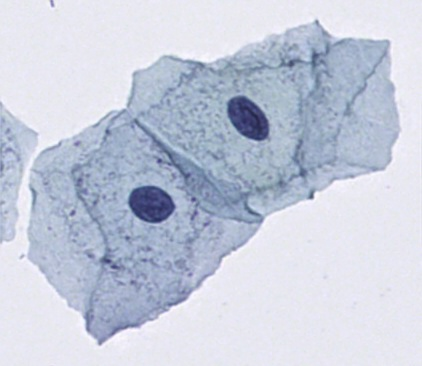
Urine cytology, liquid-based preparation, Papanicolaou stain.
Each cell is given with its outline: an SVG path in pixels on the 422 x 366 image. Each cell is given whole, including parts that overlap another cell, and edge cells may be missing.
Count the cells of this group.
In this view: 2 superficial squamous cells.
- d="M389 42L383 39L333 41L322 26L310 23L279 35L267 36L231 57L212 63L187 61L167 55L157 59L151 67L134 72L127 114L136 128L151 139L197 203L219 217L261 222L279 209L311 198L337 179L355 178L382 171L388 166L393 143L399 134L395 91L389 75Z": superficial squamous cell
- d="M125 109L110 112L81 134L42 151L29 174V258L62 298L84 317L88 333L98 343H105L119 331L141 326L160 316L169 307L182 303L215 273L227 254L251 239L263 221V215L238 188L227 181L211 177L194 162L169 149L131 111Z": superficial squamous cell